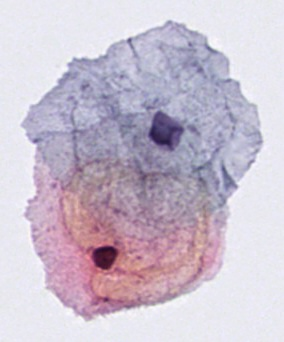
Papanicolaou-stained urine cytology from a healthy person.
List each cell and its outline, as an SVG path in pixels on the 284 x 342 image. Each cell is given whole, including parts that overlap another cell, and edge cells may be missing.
1. Superficial squamous epithelial cell: d="M175 21L115 43L102 57L74 59L55 88L30 109L22 121L23 131L36 147V163L75 196L104 235L118 241L158 239L192 227L226 206L227 199L263 144L257 109L231 77L230 63L226 56L210 47L205 36Z"
2. Superficial squamous epithelial cell: d="M196 128L175 125L149 113H126L104 120L84 131L53 129L40 136L36 150L33 189L26 207L32 224V243L45 271L46 290L69 306L82 321L92 322L137 306L156 307L178 297L192 295L202 284L214 280L221 271L227 255L230 206L224 198L221 180L210 160L205 139Z"
Cells identified: 2 superficial squamous cells.